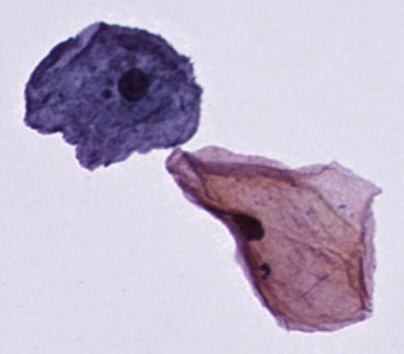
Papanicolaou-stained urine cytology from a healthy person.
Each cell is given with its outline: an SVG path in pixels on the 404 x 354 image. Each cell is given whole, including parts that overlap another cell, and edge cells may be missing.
- d="M29 77L24 93V122L34 131L58 133L65 142L75 145L80 165L86 169H98L129 158L135 151L144 153L182 145L193 138L200 122L202 89L196 81L194 67L167 41L142 29L108 23L89 25L76 36L58 43Z": superficial squamous cell
- d="M166 157L167 170L190 203L210 214L229 231L236 243L234 257L256 298L272 313L282 329L302 333H331L371 317L374 312L376 225L372 205L380 193L379 188L340 163H314L294 169L276 159L242 155L222 147H202L196 151L172 149Z": superficial squamous cell
Cells identified: 2 superficial squamous cells.